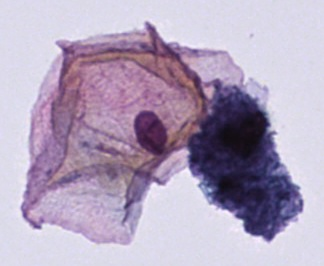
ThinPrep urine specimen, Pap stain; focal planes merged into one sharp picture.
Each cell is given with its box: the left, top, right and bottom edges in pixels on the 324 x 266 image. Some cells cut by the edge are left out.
Superficial squamous cells: left=168, top=42, right=248, bottom=95; left=23, top=24, right=211, bottom=214; left=23, top=49, right=85, bottom=203; left=189, top=80, right=282, bottom=199; left=208, top=171, right=308, bottom=239; left=27, top=161, right=153, bottom=245
6 superficial squamous cells.